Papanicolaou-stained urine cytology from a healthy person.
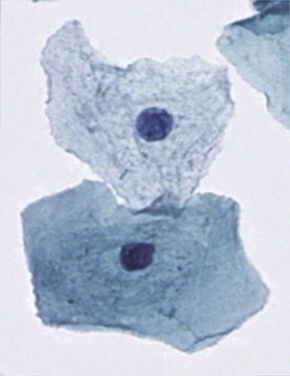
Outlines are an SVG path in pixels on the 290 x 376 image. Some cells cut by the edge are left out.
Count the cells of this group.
2 superficial squamous cells.
1. Superficial squamous epithelial cell: d="M72 20L48 39L41 53V64L47 77L45 111L53 139L63 149L85 162L133 209L160 218L173 217L197 190L223 146V134L235 113L227 70L197 56L172 58L167 62L142 58L126 68L112 66L91 48L80 24Z"
2. Superficial squamous epithelial cell: d="M21 212L23 242L33 283L35 306L42 322L51 328H67L77 332L113 330L137 338L165 342L184 352H202L219 344L247 318L261 310L269 300V288L245 254L239 234L241 207L233 198L211 192H198L182 204L164 198L151 207L137 210L120 205L104 183L87 180L69 190L43 197Z"